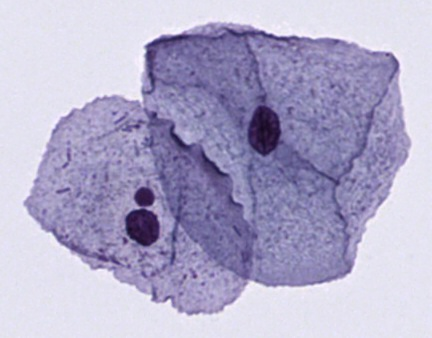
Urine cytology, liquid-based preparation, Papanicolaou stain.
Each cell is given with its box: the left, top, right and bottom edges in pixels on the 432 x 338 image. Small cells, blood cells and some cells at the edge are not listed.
1. Superficial squamous epithelial cell: left=142, top=23, right=412, bottom=287
2. Superficial squamous epithelial cell: left=24, top=95, right=256, bottom=315
2 superficial squamous cells.